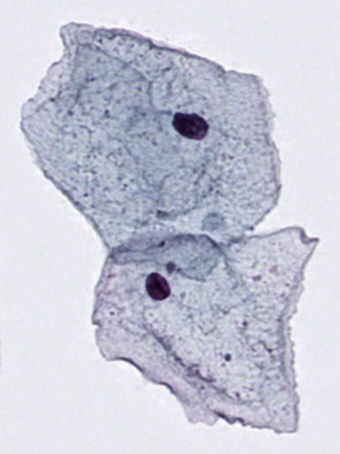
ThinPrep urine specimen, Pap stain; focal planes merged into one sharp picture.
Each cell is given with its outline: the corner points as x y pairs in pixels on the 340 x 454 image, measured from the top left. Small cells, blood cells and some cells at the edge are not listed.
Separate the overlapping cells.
2 superficial squamous cells.
1. Superficial squamous cell: [64 25 60 30 64 57 49 68 34 97 22 105 20 111 20 128 35 163 47 180 86 217 114 259 162 267 190 279 206 277 222 258 222 248 254 229 276 207 280 197 282 167 272 138 274 113 268 89 260 78 251 73 226 71 209 59 192 55 184 49 162 45 128 29 96 29 84 23]
2. Superficial squamous cell: [108 253 94 288 92 307 94 336 103 358 108 361 124 361 141 372 149 382 168 387 182 403 191 423 212 425 222 421 278 433 297 432 300 427 300 398 294 368 292 318 304 292 304 271 318 245 316 237 307 234 301 227 287 227 272 233 232 235 224 241 218 241 202 233 152 227 142 230]